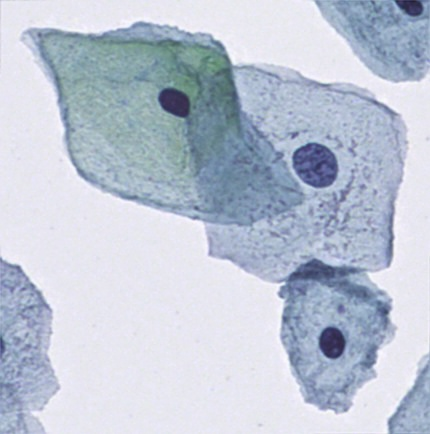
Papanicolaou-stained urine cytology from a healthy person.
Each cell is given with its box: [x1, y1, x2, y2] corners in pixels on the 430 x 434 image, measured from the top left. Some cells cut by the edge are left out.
Superficial squamous cell at [21, 23, 303, 225]
Superficial squamous cell at [189, 63, 409, 283]
Superficial squamous cell at [280, 261, 395, 413]
3 superficial squamous cells.